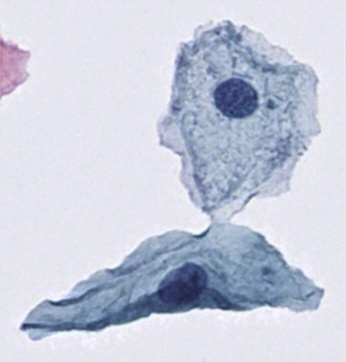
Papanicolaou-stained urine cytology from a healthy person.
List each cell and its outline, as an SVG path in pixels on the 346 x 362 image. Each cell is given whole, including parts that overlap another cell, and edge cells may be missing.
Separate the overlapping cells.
2 superficial squamous cells.
1. Superficial squamous epithelial cell: d="M219 21L200 26L192 40L178 46L171 99L166 113L158 123L157 135L161 145L181 155L179 179L196 206L214 221H229L255 197H273L288 189L296 163L314 136L321 131V125L317 121L315 71L296 62L288 52L271 45L253 29Z"
2. Superficial squamous epithelial cell: d="M323 291L310 278L290 266L283 255L258 232L242 225L217 221L201 235L175 229L148 238L120 266L96 272L78 284L66 298L51 299L38 304L23 321L21 330L31 339H43L61 331H102L137 321L153 313H184L193 309L249 311L268 305L298 313H309L321 305Z"